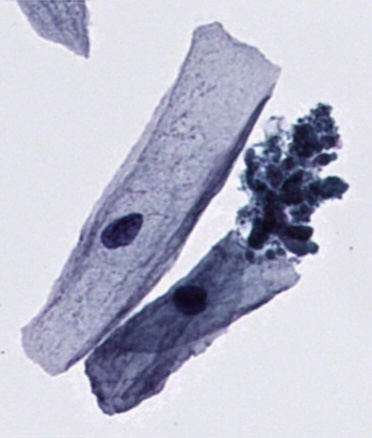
Urine cytology, liquid-based preparation, Papanicolaou stain.
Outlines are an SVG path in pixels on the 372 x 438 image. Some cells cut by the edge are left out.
Superficial squamous epithelial cell at d="M221 23H210L195 29L190 49L175 83L165 93L148 127L87 217L82 235L52 285L46 305L22 330L20 339L25 353L48 375L64 373L71 364L91 352L118 327L128 313L141 304L172 267L204 207L226 181L250 135L252 125L271 97L280 69L257 48L235 40Z"
Superficial squamous epithelial cell at d="M283 247L272 242V237L254 241L244 238L236 231H230L203 256L188 275L178 279L164 295L152 299L126 319L84 361L90 387L106 415H119L157 395L179 368L192 357L206 351L232 323L260 309L278 293L295 286L300 279L299 273Z"
Cells identified: 2 superficial squamous cells.